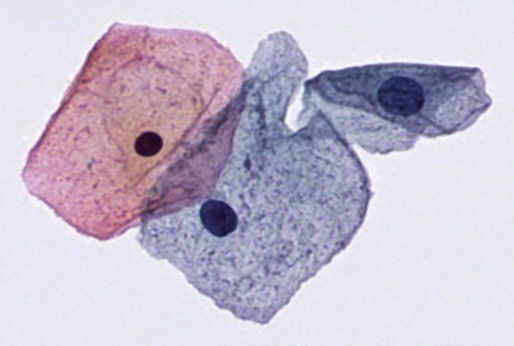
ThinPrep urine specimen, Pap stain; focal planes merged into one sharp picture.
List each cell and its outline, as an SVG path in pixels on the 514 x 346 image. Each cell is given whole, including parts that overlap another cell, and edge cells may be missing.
1. Superficial squamous epithelial cell: d="M297 123L303 134L332 137L339 145L357 143L361 148L378 154L405 151L417 147L419 139H440L470 130L492 106V98L486 93L481 65H382L336 68L322 72L308 82L304 91L305 107L300 111Z"
2. Superficial squamous epithelial cell: d="M211 36L193 29H157L143 25L113 23L92 47L48 120L41 137L32 147L21 174L28 193L45 203L59 219L77 232L101 241H110L146 220L192 207L206 198L233 154L241 125L247 115L248 70L228 48Z"
3. Superficial squamous epithelial cell: d="M289 32H273L264 37L244 73L237 93L213 115L197 137L157 178L143 201L141 229L138 234L139 246L152 259L168 261L192 287L211 295L220 308L232 312L238 320L261 325L267 324L280 313L301 287L352 241L367 217L372 196L364 161L349 148L320 110L296 129L290 125L288 115L305 85L309 65L305 53Z"
Cells identified: 3 superficial squamous cells.